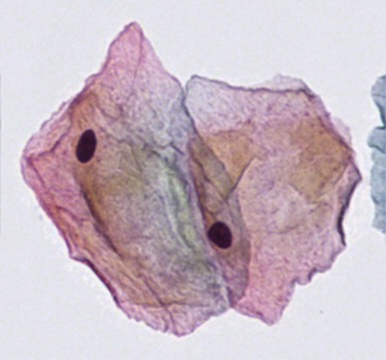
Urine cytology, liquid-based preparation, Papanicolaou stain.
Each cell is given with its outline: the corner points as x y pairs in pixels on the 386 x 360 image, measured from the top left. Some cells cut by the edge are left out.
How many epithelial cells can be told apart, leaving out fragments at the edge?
Cells identified: 2 superficial squamous cells.
- [196 75 185 82 181 98 167 119 165 134 169 143 169 166 171 172 184 183 199 214 201 231 222 279 229 306 243 316 275 326 290 304 295 289 316 274 329 269 347 247 343 226 345 213 361 180 350 132 344 123 327 112 323 100 297 78 276 76 259 86 232 86 227 82]: superficial squamous epithelial cell
- [132 22 109 44 100 71 86 79 80 93 63 104 30 137 19 166 23 180 33 190 44 213 59 230 70 258 89 266 103 280 115 304 125 315 154 330 184 338 209 318 223 315 229 308 239 304 249 284 251 238 239 207 232 175 196 128 186 106 183 86 163 68 138 23]: superficial squamous epithelial cell